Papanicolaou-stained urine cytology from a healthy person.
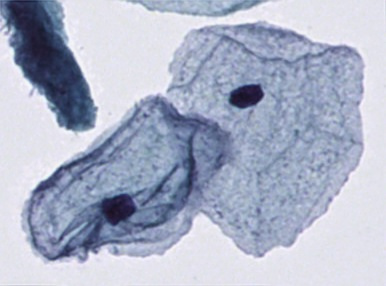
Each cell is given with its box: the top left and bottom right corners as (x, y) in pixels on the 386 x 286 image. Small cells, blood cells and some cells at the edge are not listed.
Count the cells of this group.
In this view: 2 superficial squamous cells.
Superficial squamous cells: (165, 21), (365, 257); (21, 95), (233, 263)